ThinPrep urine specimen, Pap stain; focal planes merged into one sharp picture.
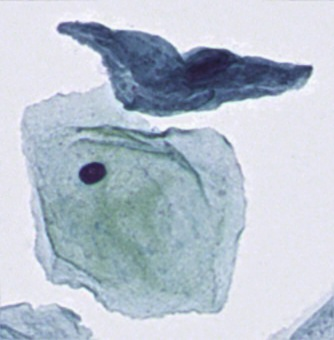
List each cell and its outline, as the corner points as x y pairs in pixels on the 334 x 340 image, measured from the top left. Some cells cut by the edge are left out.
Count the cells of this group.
In this view: 2 superficial squamous cells.
- [57 26 59 32 100 54 113 96 124 109 161 118 183 112 209 112 223 102 264 98 297 90 306 83 313 72 305 64 283 64 256 56 237 56 223 48 195 48 181 54 159 36 145 32 117 32 101 24 63 22]: superficial squamous cell
- [28 106 21 118 21 148 27 162 29 182 33 186 31 211 37 224 35 254 50 282 69 288 85 288 110 312 138 320 183 312 217 314 227 301 233 279 237 244 245 228 247 206 243 172 228 139 213 128 167 128 163 134 129 128 122 124 123 112 109 86 99 86 87 92 56 94 49 100]: superficial squamous cell